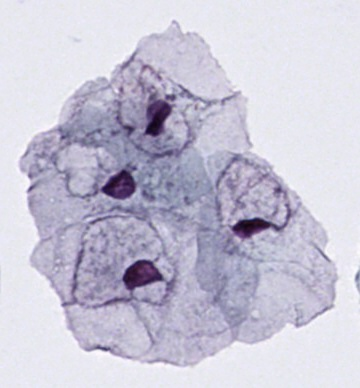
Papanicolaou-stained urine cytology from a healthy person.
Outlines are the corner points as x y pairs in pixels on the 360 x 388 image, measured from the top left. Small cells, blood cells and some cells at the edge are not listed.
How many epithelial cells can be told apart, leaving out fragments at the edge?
4 superficial squamous cells.
- [170 19 155 33 149 33 137 40 123 63 103 78 79 105 70 108 60 123 59 133 64 141 73 142 81 150 106 162 148 193 153 200 171 210 180 211 212 190 233 164 242 161 256 143 249 128 251 97 237 86 204 35 184 29 176 19]: superficial squamous cell
- [88 80 69 97 60 112 57 127 36 134 18 164 32 181 26 200 40 234 40 242 30 256 31 264 48 278 66 305 100 306 128 300 158 280 172 280 189 270 196 241 206 232 209 238 208 264 213 276 212 290 229 318 237 320 246 308 246 296 226 273 234 243 220 224 212 170 204 154 196 146 196 129 207 106 196 98 186 98 181 102 163 95 139 99 118 92 113 82 107 78]: superficial squamous cell
- [224 152 206 158 202 164 209 189 198 211 196 279 216 300 234 338 247 344 256 344 269 339 286 326 306 326 319 315 328 312 334 304 338 272 333 261 324 252 328 241 324 228 266 160 254 154]: superficial squamous cell
- [211 187 190 210 150 208 146 204 124 206 72 220 42 235 31 254 30 264 45 275 62 301 68 329 83 350 108 352 116 357 146 364 194 366 221 351 237 338 238 328 252 308 258 273 254 262 243 252 235 233 222 224]: superficial squamous cell